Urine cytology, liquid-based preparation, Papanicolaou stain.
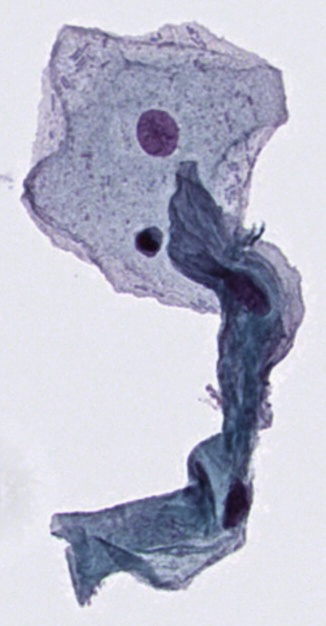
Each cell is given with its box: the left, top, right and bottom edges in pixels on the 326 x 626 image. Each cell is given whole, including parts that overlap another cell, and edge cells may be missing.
1. Superficial squamous epithelial cell: left=21, top=21, right=289, bottom=313
2. Superficial squamous epithelial cell: left=167, top=165, right=305, bottom=431
3. Superficial squamous epithelial cell: left=184, top=398, right=262, bottom=549
4. Superficial squamous epithelial cell: left=49, top=459, right=251, bottom=607
In this view: 4 superficial squamous cells.